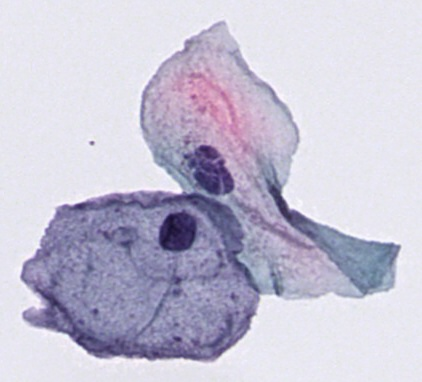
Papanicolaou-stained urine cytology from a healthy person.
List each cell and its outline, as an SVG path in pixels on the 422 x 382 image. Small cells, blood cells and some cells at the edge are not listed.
Superficial squamous epithelial cell at d="M187 39L182 50L157 69L145 87L141 97V133L155 162L177 181L185 193L198 201L214 227L221 248L232 266L261 294L278 295L283 299H316L329 293L341 297H361L390 290L395 283L398 244L375 243L343 235L335 229L315 223L291 207L284 199L283 189L290 175L293 155L299 145V131L289 107L248 67L229 33L227 23L219 21L201 34Z"
Superficial squamous epithelial cell at d="M60 206L47 227L39 250L21 269V281L43 303L41 307L25 311V323L39 329L65 333L81 348L99 359H190L211 363L222 356L248 331L259 306L261 292L249 269L239 260L245 240V229L227 203L202 193L178 195L168 191L109 193L75 205Z"
Cells identified: 2 superficial squamous cells.